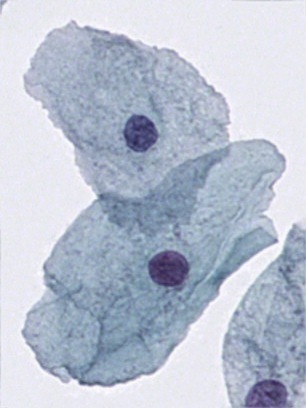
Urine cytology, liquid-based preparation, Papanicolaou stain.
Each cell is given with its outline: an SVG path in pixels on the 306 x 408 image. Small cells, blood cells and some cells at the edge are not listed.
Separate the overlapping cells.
In this view: 3 superficial squamous cells.
Superficial squamous epithelial cell at d="M53 31L33 56L23 84L27 94L45 106L53 124L74 144L75 162L87 184L99 197L98 202L113 222L143 232H162L186 221L197 206L199 192L206 185L212 171L223 160L231 144L227 132L231 116L224 98L204 81L189 62L169 48H151L120 34L79 26L73 22Z"
Superficial squamous epithelial cell at d="M271 142L265 140L235 142L177 165L157 187L144 196L135 198L119 192H105L99 195L67 228L43 264V282L47 292L34 305L23 327V338L41 366L63 382L75 381L87 386H116L157 372L187 335L192 323L216 299L223 282L250 257L276 243L277 230L267 216V210L273 202L275 183L285 170V158Z"
Superficial squamous epithelial cell at d="M299 226L295 227L297 236L295 238L289 234L287 246L280 257L269 264L252 283L233 312L223 338V372L229 402L234 407L303 406L305 261L303 231Z"